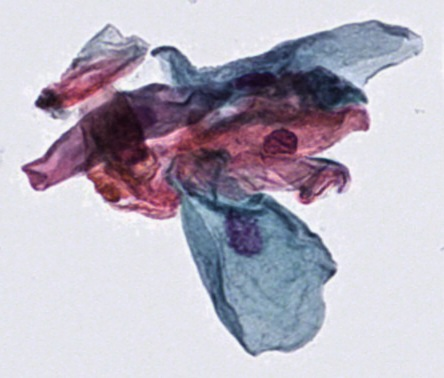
Touching or overlapping cells in a urine cytology slide.
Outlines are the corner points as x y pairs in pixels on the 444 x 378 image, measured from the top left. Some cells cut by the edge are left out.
Superficial squamous cell at [425 42 408 26 361 23 301 40 280 43 230 64 213 68 199 67 194 58 184 55 174 46 155 46 149 54 168 80 176 99 186 107 210 115 249 119 270 114 314 115 354 108 361 104 362 93 374 78 421 57]
Superficial squamous cell at [259 90 247 85 149 83 115 93 63 129 38 159 23 167 26 184 32 193 51 191 48 189 80 168 193 131 236 109 248 98 257 95]
Superficial squamous cell at [370 116 357 101 335 103 329 100 322 92 322 86 326 84 342 86 343 83 328 73 314 71 292 75 278 91 238 97 229 103 228 111 218 111 214 108 202 112 187 127 186 135 191 149 175 161 172 174 190 196 218 197 231 205 242 205 260 193 294 191 300 195 316 193 326 187 342 190 348 185 348 176 332 167 331 161 324 155 350 133 367 130 370 127]
Superficial squamous cell at [93 80 84 89 79 109 82 152 91 182 111 206 125 215 154 224 177 221 180 216 173 215 190 202 202 178 197 152 189 147 170 147 159 143 149 135 140 122 126 88 119 81 111 78]
Superficial squamous cell at [185 189 186 197 181 218 190 253 214 303 214 310 228 331 252 355 260 355 266 351 294 351 310 343 321 329 326 317 322 289 338 270 334 257 322 239 302 219 265 194 252 193 237 201 228 199 219 188 224 183 222 177 214 182 199 183 193 189]
5 superficial squamous cells.